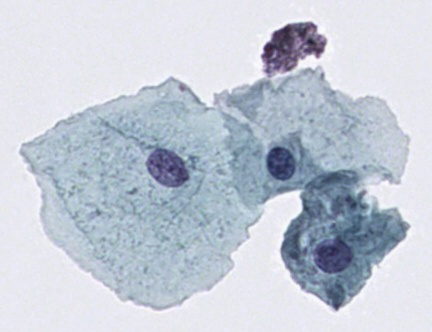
Touching or overlapping cells in a urine cytology slide.
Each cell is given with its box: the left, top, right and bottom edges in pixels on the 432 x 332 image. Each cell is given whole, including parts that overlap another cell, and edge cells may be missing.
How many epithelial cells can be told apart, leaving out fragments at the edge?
3 superficial squamous cells.
Superficial squamous epithelial cell at left=214, top=68, right=410, bottom=206
Superficial squamous epithelial cell at left=20, top=78, right=274, bottom=310
Superficial squamous epithelial cell at left=280, top=172, right=410, bottom=310